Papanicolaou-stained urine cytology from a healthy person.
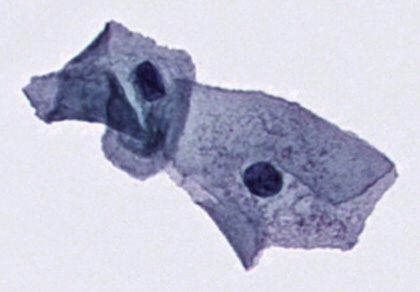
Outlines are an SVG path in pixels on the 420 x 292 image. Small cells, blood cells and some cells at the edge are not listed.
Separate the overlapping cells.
In this view: 2 superficial squamous cells.
1. Superficial squamous epithelial cell: d="M111 22L87 49L72 58L65 67L54 73L31 78L24 88V96L42 122L81 120L103 124L106 130L100 146L104 156L116 168L131 177L146 180L162 171L172 160L188 117L190 96L196 84V68L188 52L160 47L152 38L132 32L118 22Z"
2. Superficial squamous epithelial cell: d="M146 118L156 156L172 181L210 215L248 274L255 271L264 253L272 249L322 248L350 253L356 248L368 216L396 179L395 165L370 141L354 131L339 128L333 122L323 120L295 102L270 96L259 90L199 86L181 78L174 79Z"